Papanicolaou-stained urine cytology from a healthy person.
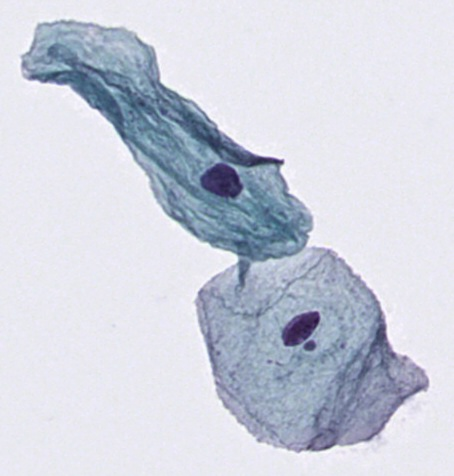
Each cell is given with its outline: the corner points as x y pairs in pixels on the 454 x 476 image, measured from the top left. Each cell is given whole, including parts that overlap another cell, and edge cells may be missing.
1. Superficial squamous epithelial cell: [36 27 33 43 21 60 22 74 33 82 67 86 101 112 114 125 132 152 135 162 146 172 152 194 169 218 183 226 197 240 214 248 239 254 243 260 251 262 290 258 304 251 309 243 313 216 307 206 290 192 283 177 283 161 255 154 222 133 194 102 163 85 159 79 156 54 149 44 121 26 107 28 91 22 59 20 43 22]
2. Superficial squamous epithelial cell: [320 246 286 248 269 256 243 258 206 281 195 298 197 322 207 346 219 400 257 442 292 452 326 450 335 444 352 444 369 439 380 431 389 416 412 394 412 390 401 386 395 378 394 369 401 356 391 349 387 341 385 316 378 300 340 255]
2 superficial squamous cells.